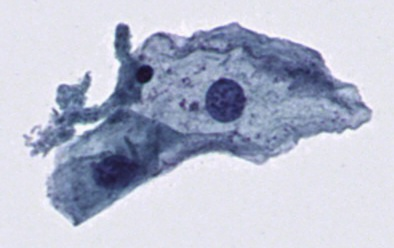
Touching or overlapping cells in a urine cytology slide.
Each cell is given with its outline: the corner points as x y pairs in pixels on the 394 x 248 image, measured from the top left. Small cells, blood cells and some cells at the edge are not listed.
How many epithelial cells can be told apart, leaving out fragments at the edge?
2 superficial squamous cells.
Superficial squamous cell at [113 114 114 118 129 115 147 148 165 170 171 170 179 162 207 152 233 154 251 163 263 164 272 157 289 151 301 138 317 134 339 134 358 128 371 118 371 110 363 103 354 85 337 80 321 55 313 49 285 39 257 34 238 24 227 24 185 38 165 32 149 37 121 64 119 82 125 92 126 104]
Superficial squamous cell at [182 136 165 124 151 122 134 110 115 112 103 124 85 132 73 144 59 150 57 166 47 182 49 202 70 223 78 226 128 195 143 182 173 170 186 158]